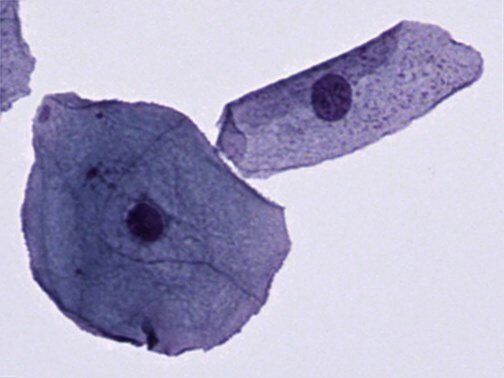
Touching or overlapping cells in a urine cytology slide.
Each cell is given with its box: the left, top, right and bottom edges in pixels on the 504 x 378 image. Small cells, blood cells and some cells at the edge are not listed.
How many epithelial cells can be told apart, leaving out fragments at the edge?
In this view: 2 superficial squamous cells.
Superficial squamous epithelial cell at left=216, top=21, right=482, bottom=179
Superficial squamous epithelial cell at left=20, top=93, right=292, bottom=355